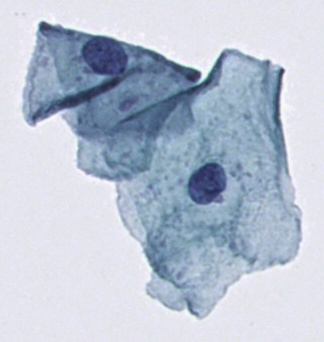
ThinPrep urine specimen, Pap stain; focal planes merged into one sharp picture.
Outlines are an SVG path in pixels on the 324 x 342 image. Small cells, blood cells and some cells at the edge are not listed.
- d="M40 24L24 87V118L35 125L62 113L80 140L78 165L91 175L110 181H123L145 170L152 161L156 139L170 129H181L187 125L192 99L202 81L201 73L191 67L176 65L149 49L134 47L110 37L78 33L54 23Z": superficial squamous epithelial cell
- d="M236 49H224L207 80L199 86L126 117L104 139V153L112 178L116 182V205L122 223L143 247L152 267V279L147 285V293L167 308L186 311L197 319H204L228 287L244 273L290 263L297 255L302 240V214L294 199L280 117V91L284 70L276 63L254 59Z": superficial squamous epithelial cell
In this view: 2 superficial squamous cells.